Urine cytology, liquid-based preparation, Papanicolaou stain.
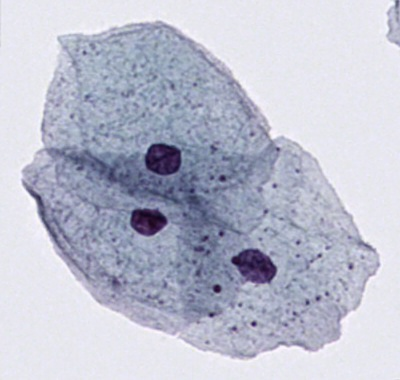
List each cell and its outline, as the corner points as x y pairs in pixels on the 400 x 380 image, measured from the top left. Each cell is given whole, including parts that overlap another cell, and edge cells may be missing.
Superficial squamous cell at [61 36 54 78 50 82 44 102 42 141 46 152 87 197 103 204 126 198 137 204 153 204 170 210 182 209 193 218 241 234 247 234 258 224 264 212 262 186 272 173 275 157 269 124 232 72 210 50 163 22 136 22 112 28 96 36]
Superficial squamous cell at [23 167 23 186 35 199 39 216 57 254 82 288 96 301 131 321 168 335 176 335 197 319 225 312 234 305 243 282 253 269 254 246 241 232 213 224 196 197 192 176 184 169 149 156 104 153 89 149 59 149 49 144 40 146 34 160]
Superficial squamous cell at [293 140 275 140 266 151 252 157 236 157 213 149 200 149 196 152 195 159 188 164 189 207 179 231 177 276 184 321 178 337 183 344 211 355 236 360 266 355 281 345 302 346 306 353 311 354 330 345 340 335 343 319 359 308 366 284 377 271 377 255 366 246 355 223 325 181 318 161]
3 superficial squamous cells.